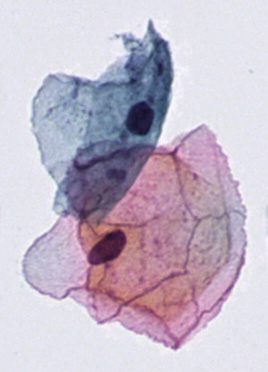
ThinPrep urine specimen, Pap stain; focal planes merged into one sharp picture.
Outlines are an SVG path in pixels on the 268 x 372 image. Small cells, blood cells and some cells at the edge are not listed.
Superficial squamous epithelial cell at d="M154 26L149 28L141 43L130 55L114 62L99 80L92 82L68 74H50L34 97L30 119L32 132L38 140L45 168L58 181L54 210L60 216L88 224L102 223L124 198L156 149L170 104L174 69L170 49Z"
Superficial squamous epithelial cell at d="M212 128L199 126L173 144L157 148L142 144H125L108 148L90 146L82 151L58 188L56 210L60 218L46 234L33 242L24 256L22 272L26 282L39 293L52 299L77 301L87 309L94 321L100 324L116 322L128 331L146 336L170 349L182 348L214 320L224 306L241 274L248 244L245 204L240 196L238 182L232 175Z"
Cells identified: 2 superficial squamous cells.